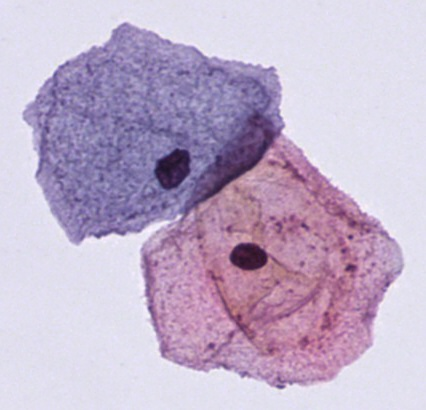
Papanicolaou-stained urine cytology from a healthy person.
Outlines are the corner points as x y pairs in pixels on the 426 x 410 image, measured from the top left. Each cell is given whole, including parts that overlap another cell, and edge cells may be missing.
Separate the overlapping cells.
2 superficial squamous cells.
1. Superficial squamous epithelial cell: [277 71 263 65 207 58 193 46 173 43 129 23 118 26 105 45 91 47 63 63 39 89 37 97 24 111 23 119 33 128 33 145 39 153 35 179 45 193 51 213 67 237 75 243 83 243 87 237 135 233 153 223 175 219 205 199 217 195 223 187 251 170 283 131 283 120 279 115 281 85]
2. Superficial squamous epithelial cell: [256 121 228 141 215 162 200 176 195 184 193 203 143 243 141 272 145 281 145 303 151 327 157 335 161 357 177 365 198 371 229 369 241 377 259 379 279 389 287 385 327 383 334 380 342 368 362 356 373 345 373 325 377 309 389 285 403 271 401 247 393 241 383 225 361 211 350 196 330 184 307 161 298 146 282 134 281 127 267 121]